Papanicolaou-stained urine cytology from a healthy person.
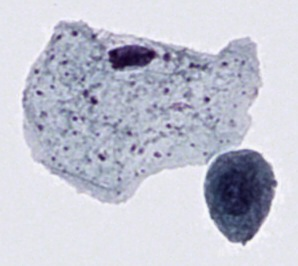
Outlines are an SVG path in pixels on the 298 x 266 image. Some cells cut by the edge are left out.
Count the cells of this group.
In this view: 2 superficial squamous cells.
1. Superficial squamous cell: d="M29 69L23 92V134L33 159L68 182L72 188L103 203L116 205L130 198L143 179L162 169L204 165L215 156L239 146L251 127L249 108L261 87L257 49L246 37L234 40L221 53L211 55L170 43L151 41L145 37L98 31L82 21H60L56 24L47 47Z"
2. Superficial squamous cell: d="M238 149L216 158L209 165L203 191L208 212L221 233L235 243H247L254 238L271 211L277 192V181L272 167L263 155L251 149Z"